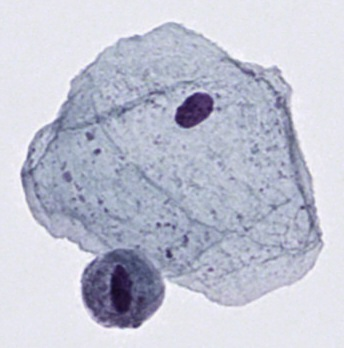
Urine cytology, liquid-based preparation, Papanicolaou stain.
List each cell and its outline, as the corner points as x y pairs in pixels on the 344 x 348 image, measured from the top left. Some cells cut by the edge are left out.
Superficial squamous epithelial cell at [166 22 148 34 118 40 104 49 73 80 56 119 39 129 30 142 20 176 26 202 32 216 53 236 72 240 84 251 92 254 140 254 175 285 204 294 212 302 222 306 244 306 264 296 266 292 301 279 314 266 324 246 311 176 302 158 292 122 292 90 276 67 240 62 198 33 176 22]
Superficial squamous epithelial cell at [104 253 91 261 82 274 82 302 93 319 106 328 138 328 163 303 166 283 142 252 118 250]
In this view: 2 superficial squamous cells.